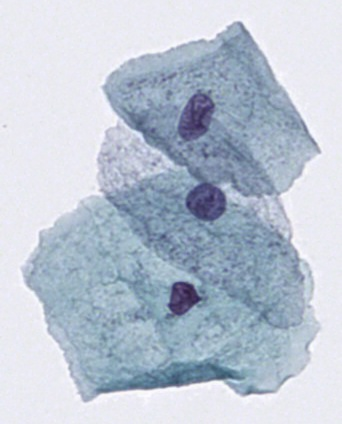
Touching or overlapping cells in a urine cytology slide.
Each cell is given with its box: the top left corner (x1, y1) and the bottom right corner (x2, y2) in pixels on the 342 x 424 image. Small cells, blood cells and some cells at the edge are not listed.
Superficial squamous cells: x1=103, y1=22, x2=321, y2=196; x1=99, y1=104, x2=306, y2=327; x1=22, y1=162, x2=319, y2=402
In this view: 3 superficial squamous cells.